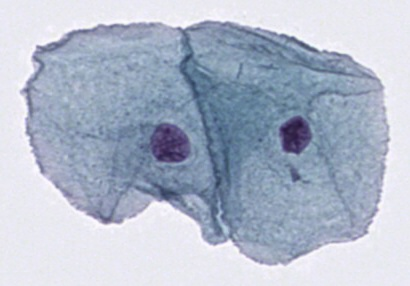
Urine cytology, liquid-based preparation, Papanicolaou stain.
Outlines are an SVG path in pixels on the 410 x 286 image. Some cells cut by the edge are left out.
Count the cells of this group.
2 superficial squamous cells.
Superficial squamous cell at d="M187 27L183 32L185 53L181 61V73L201 113L209 155L221 189V219L237 249L246 258L260 265H287L323 245L355 241L366 234L379 207L385 177V159L389 151L383 85L376 74L355 63L351 57L341 53L317 51L297 38L265 29L222 21H201Z"
Superficial squamous cell at d="M37 47L33 53L35 71L23 88L27 103L25 133L38 169L75 209L101 223L115 225L139 215L154 201H166L198 222L209 243L219 245L231 237L233 226L241 212L237 191L241 165L255 149L267 127L263 99L253 85L220 77L210 71L196 55L185 30L161 23H109L90 29H75L54 43Z"